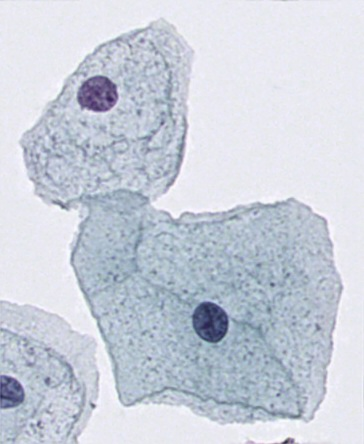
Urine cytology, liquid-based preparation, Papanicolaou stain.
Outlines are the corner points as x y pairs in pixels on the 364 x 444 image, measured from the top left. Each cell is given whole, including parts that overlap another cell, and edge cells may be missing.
1. Superficial squamous epithelial cell: [171 23 157 20 100 45 71 73 62 92 46 106 39 121 24 134 20 144 24 152 26 171 37 194 44 202 66 210 77 210 82 214 99 210 136 210 166 194 174 184 186 150 186 98 194 56 189 45]
2. Superficial squamous epithelial cell: [82 202 82 219 72 242 70 262 88 310 96 320 102 340 108 348 116 392 121 403 126 406 184 406 198 416 220 424 253 424 276 418 308 422 314 418 326 396 326 370 332 356 332 334 342 296 342 280 334 264 334 248 328 223 323 217 297 200 243 204 222 212 186 212 178 218 158 208 152 208 145 198 130 190 114 190 90 196]
2 superficial squamous cells.